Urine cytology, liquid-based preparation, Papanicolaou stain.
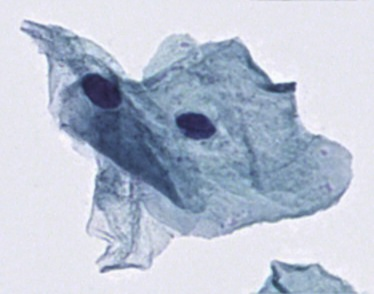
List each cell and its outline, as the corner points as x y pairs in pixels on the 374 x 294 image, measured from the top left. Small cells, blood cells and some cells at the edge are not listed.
- [23 21 22 32 39 45 45 62 50 65 49 112 55 124 88 146 107 166 135 184 171 199 188 210 200 207 201 196 189 173 172 125 122 64 105 47 88 37 44 21]: superficial squamous epithelial cell
- [93 141 106 158 117 163 133 177 137 187 137 199 142 207 180 235 210 239 254 223 272 223 291 217 312 215 340 200 351 181 351 153 331 139 313 135 304 128 297 113 295 84 271 81 239 39 197 45 185 36 169 37 148 66 141 83 122 82 121 101 103 121]: superficial squamous epithelial cell
- [78 76 69 83 59 101 59 118 69 145 77 153 89 158 94 165 92 218 89 231 91 235 102 238 105 243 100 252 98 266 140 266 145 270 152 270 150 266 155 258 175 243 198 219 203 189 197 161 158 115 138 99 136 90 128 83 101 74]: superficial squamous epithelial cell
In this view: 3 superficial squamous cells.